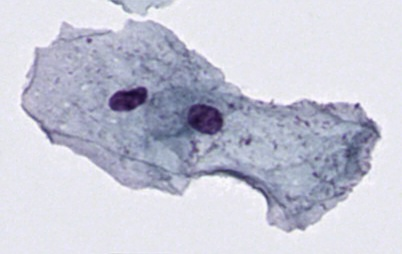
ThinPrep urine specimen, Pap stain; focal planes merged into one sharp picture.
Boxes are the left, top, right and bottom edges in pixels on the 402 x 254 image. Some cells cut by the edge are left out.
- left=21, top=19, right=225, bottom=195: superficial squamous cell
- left=143, top=79, right=381, bottom=231: superficial squamous cell
2 superficial squamous cells.